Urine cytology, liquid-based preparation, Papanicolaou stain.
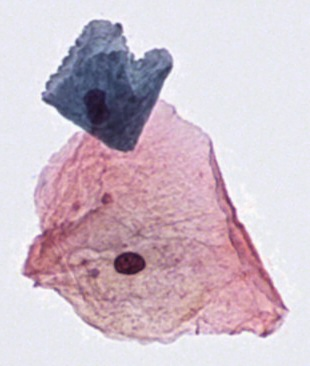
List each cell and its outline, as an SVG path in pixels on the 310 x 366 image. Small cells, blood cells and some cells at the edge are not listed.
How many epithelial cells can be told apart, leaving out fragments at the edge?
Cells identified: 2 superficial squamous cells.
1. Superficial squamous epithelial cell: d="M97 19L85 26L59 70L47 82L42 100L113 150L126 153L135 147L173 63L170 54L164 49H152L146 56L135 58L125 41L122 25Z"
2. Superficial squamous epithelial cell: d="M51 155L38 175L33 195L41 224V235L32 241L21 271L35 285L59 293L86 324L111 339L136 341L141 345H170L184 335L253 333L259 337H270L287 321L289 311L286 303L271 281L249 231L240 222L235 205L229 197L212 140L201 128L179 117L171 104L165 101L153 104L141 124L133 129L116 123L101 135H71L65 145Z"